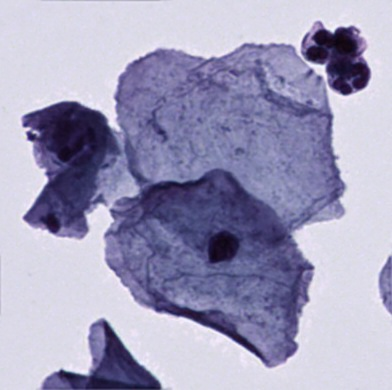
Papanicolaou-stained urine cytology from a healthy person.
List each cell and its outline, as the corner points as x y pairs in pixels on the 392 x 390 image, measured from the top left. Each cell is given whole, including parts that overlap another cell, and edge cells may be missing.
1. Superficial squamous cell: [74 101 32 111 22 119 23 127 32 141 34 159 50 178 42 196 47 197 68 222 84 218 97 205 100 171 122 149 120 135 111 130 102 113 84 108]
2. Superficial squamous cell: [290 45 250 43 240 46 224 57 212 59 192 56 176 49 156 49 130 63 118 80 116 115 126 161 140 185 140 192 136 197 137 205 142 211 160 219 168 229 190 244 216 257 222 255 227 241 232 237 258 243 278 243 288 233 308 223 334 219 342 213 340 198 346 185 340 176 332 149 332 112 324 81]
3. Superficial squamous cell: [158 165 146 145 134 134 125 129 114 129 47 180 33 201 25 221 30 226 64 241 89 238 91 235 86 234 86 210 94 204 120 208 146 198 159 181]
4. Superficial squamous cell: [115 209 116 221 104 233 104 260 120 277 138 305 162 315 183 317 211 327 254 354 266 367 282 365 298 351 296 333 301 311 308 301 308 287 314 277 313 265 304 257 276 213 264 201 243 188 229 172 215 169 191 181 162 181 147 185 138 198]
Cells identified: 4 superficial squamous cells.